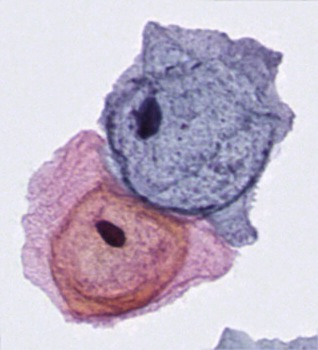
Urine cytology, liquid-based preparation, Papanicolaou stain.
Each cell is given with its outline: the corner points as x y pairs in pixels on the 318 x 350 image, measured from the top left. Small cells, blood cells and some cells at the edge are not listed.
Superficial squamous epithelial cell at [151 21 143 27 143 47 138 57 120 76 106 97 103 113 97 121 97 127 107 141 109 165 123 191 157 214 170 219 207 219 222 240 233 247 246 247 257 239 257 233 249 222 249 210 255 198 257 183 278 145 293 125 295 117 281 101 275 87 275 75 283 57 279 52 265 48 250 37 232 41 215 29 184 29 179 25 163 25]
Superficial squamous epithelial cell at [27 183 27 209 21 221 25 233 21 249 23 273 29 281 46 292 67 322 109 329 125 319 157 311 177 301 195 285 221 279 230 272 237 261 237 251 220 236 210 216 191 215 175 207 157 205 132 192 116 171 107 144 93 129 79 131 58 148 34 172]
In this view: 2 superficial squamous cells.